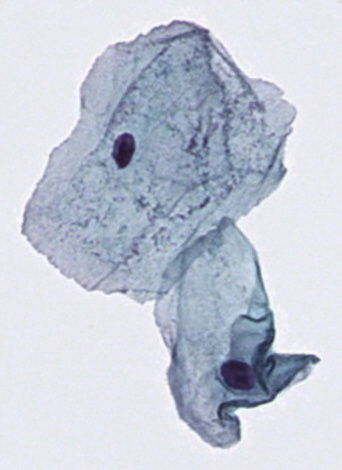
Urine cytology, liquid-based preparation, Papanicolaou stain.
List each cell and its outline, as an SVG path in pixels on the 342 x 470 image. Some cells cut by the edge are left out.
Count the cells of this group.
2 superficial squamous cells.
Superficial squamous epithelial cell at d="M190 21H171L132 41L113 43L97 57L81 85V108L76 129L69 139L51 151L47 169L26 205L21 225L26 240L63 275L83 288L102 293H126L140 303H148L161 297L184 278L196 260L216 248L230 234L236 220L271 195L285 176L283 151L296 117L295 107L286 101L275 83L245 77L225 47L206 28Z"
Superficial squamous epithelial cell at d="M225 223L188 244L173 261L167 288L153 305V317L171 352L167 381L179 417L212 446L230 449L241 441L238 412L241 409L271 403L283 390L306 380L319 359L316 355H290L274 351L275 318L263 286L259 259L249 239L236 226Z"